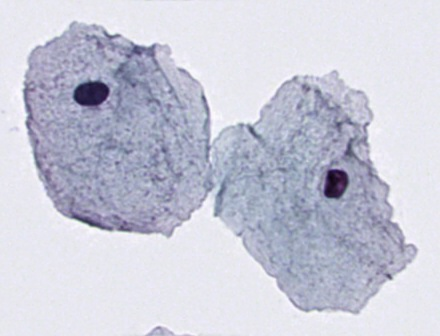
Urine cytology, liquid-based preparation, Papanicolaou stain.
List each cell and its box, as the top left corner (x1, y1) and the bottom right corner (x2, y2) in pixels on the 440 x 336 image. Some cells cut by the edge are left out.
Superficial squamous epithelial cell at x1=24, y1=22, x2=214, y2=236
Superficial squamous epithelial cell at x1=210, y1=70, x2=418, y2=314
Cells identified: 2 superficial squamous cells.